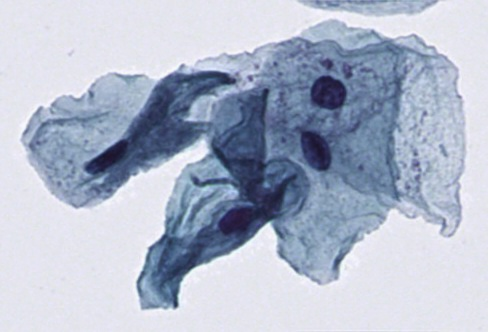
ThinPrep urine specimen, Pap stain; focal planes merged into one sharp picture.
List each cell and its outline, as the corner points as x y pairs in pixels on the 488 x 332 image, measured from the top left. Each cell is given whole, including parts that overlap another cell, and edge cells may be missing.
Superficial squamous epithelial cell at [194 73 182 67 158 83 144 74 108 74 98 78 80 98 60 96 50 106 33 113 23 132 22 144 29 163 50 192 68 205 91 208 105 201 136 174 162 165 208 134 207 120 192 119 186 114 195 96]
Superficial squamous epithelial cell at [242 62 235 72 235 92 241 108 265 135 291 153 300 164 325 174 342 177 360 189 377 195 401 215 422 214 436 221 447 240 461 232 462 200 469 159 469 123 461 66 453 52 442 43 423 35 395 37 376 28 338 18 280 39]
Superficial squamous epithelial cell at [185 62 176 72 179 97 204 141 223 162 236 184 252 196 258 209 273 219 277 231 276 248 299 270 305 282 340 282 340 269 346 255 389 220 398 203 397 125 407 57 403 46 395 41 384 41 348 48 338 42 316 44 309 38 298 37 273 42 251 51 219 54]
Superficial squamous epithelial cell at [266 86 241 88 220 95 209 102 207 125 212 135 212 145 181 171 170 191 165 211 166 231 147 254 138 281 143 312 180 309 182 284 192 271 205 263 237 253 260 239 275 224 279 207 268 184]
In this view: 4 superficial squamous cells.